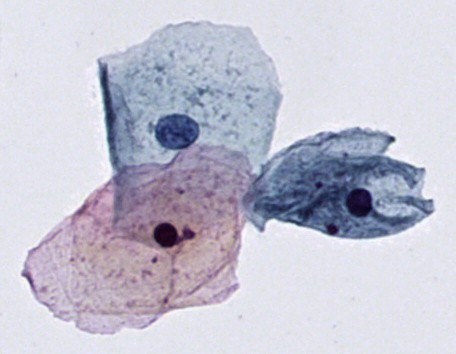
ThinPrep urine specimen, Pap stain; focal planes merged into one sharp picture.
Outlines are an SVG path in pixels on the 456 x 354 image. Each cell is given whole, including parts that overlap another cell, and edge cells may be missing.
Superficial squamous cell at d="M248 28L216 25L210 21L177 23L163 27L140 45H134L126 51L103 55L98 59L110 163L116 171L112 181L116 193V223L124 233L139 239L157 240L164 238L169 231L185 235L202 233L232 207L241 206L253 188L256 174L270 152L276 116L282 105V93L272 59L263 52L254 33Z"
Superficial squamous cell at d="M436 203L432 199H426L422 194L426 177L424 169L383 156L390 144L386 133L354 127L342 131L316 133L276 153L245 193L242 209L253 226L260 231L270 221L276 220L312 228L338 239H381L416 226L434 213Z"
Superficial squamous cell at d="M255 167L249 158L238 150L197 143L182 149L166 167L132 165L118 171L111 180L91 192L72 215L55 226L29 253L24 261L22 275L29 283L32 295L56 318L72 321L82 332L97 335H114L122 329H144L166 311L216 305L226 301L238 289L236 265L242 246L244 207L256 181Z"
In this view: 3 superficial squamous cells.